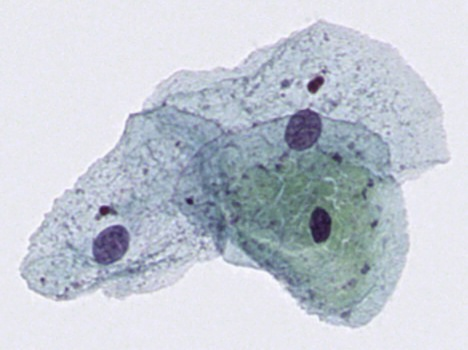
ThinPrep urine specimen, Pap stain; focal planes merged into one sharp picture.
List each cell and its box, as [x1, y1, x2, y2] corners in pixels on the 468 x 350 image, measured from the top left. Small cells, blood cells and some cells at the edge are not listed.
Superficial squamous epithelial cell at [141, 21, 450, 243]
Superficial squamous epithelial cell at [176, 111, 410, 329]
Superficial squamous epithelial cell at [20, 105, 230, 301]
Cells identified: 3 superficial squamous cells.